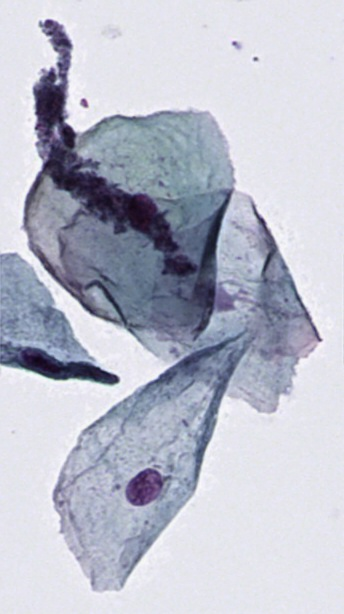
Touching or overlapping cells in a urine cytology slide.
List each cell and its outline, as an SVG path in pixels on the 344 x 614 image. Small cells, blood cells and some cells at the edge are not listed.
Superficial squamous epithelial cell at d="M65 123L59 127L55 138L38 146L44 166L31 185L22 218L30 251L88 313L124 326L143 346L163 361L177 363L190 358L201 347L218 307L216 249L222 221L234 195V167L230 159V147L215 118L206 111H160L137 117L112 115L82 133L75 132Z"
Superficial squamous epithelial cell at d="M87 200L61 229L59 253L62 273L94 289L145 353L172 376L188 385L252 406L257 411L280 412V399L310 362L314 350L322 341V333L281 251L265 203L259 195L169 198L129 192L101 195Z"
Superficial squamous epithelial cell at d="M230 351L222 349L200 353L172 365L154 381L131 392L79 434L78 441L60 472L52 501L60 516L62 535L96 591H118L124 587L136 563L178 515L198 486L204 450L214 431L218 405L223 397L226 377L232 364Z"
3 superficial squamous cells.